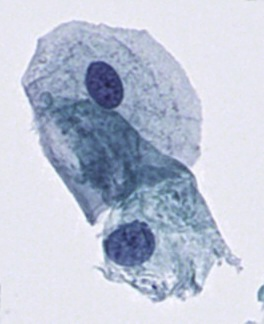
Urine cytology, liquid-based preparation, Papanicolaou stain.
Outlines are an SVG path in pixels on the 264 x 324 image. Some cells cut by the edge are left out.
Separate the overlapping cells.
In this view: 2 superficial squamous cells.
Superficial squamous cell at d="M68 22L39 39L33 58L22 76V86L33 108L34 129L40 138L43 153L82 206L86 218L91 222H98L107 209L120 205L139 188L176 177L198 159L202 109L194 88L177 61L148 33L104 24Z"
Superficial squamous cell at d="M138 138L118 155V172L109 191L111 210L103 222L100 236L102 256L98 271L108 281L128 286L152 302H164L170 298L190 300L201 292L210 270L218 263L227 262L240 270L242 262L232 254L223 240L214 216L200 194L194 174L180 163L162 156L155 147Z"